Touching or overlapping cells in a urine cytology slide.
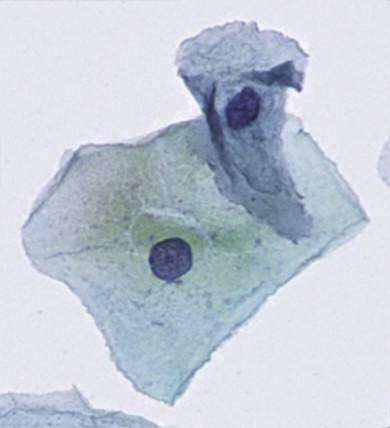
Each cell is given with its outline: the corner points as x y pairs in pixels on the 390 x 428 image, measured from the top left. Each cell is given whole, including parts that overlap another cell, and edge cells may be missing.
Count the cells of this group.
Cells identified: 2 superficial squamous cells.
1. Superficial squamous cell: [207 27 197 36 185 39 177 57 178 75 191 88 201 106 201 114 189 128 187 148 190 153 199 155 209 163 220 191 228 199 249 209 257 223 271 226 287 241 300 244 313 236 318 223 313 210 306 206 306 197 300 193 292 178 285 154 285 141 281 135 289 121 286 110 288 90 293 88 302 91 310 55 284 30 262 30 254 20 246 24 231 21 222 26]
2. Superficial squamous cell: [290 111 241 107 214 108 204 111 192 120 165 124 136 137 115 142 83 143 74 150 65 149 58 158 56 174 42 186 29 209 22 241 34 270 41 276 67 285 103 337 113 365 147 398 175 407 195 376 209 365 215 351 241 332 271 294 308 267 354 240 369 224 369 218 356 191 338 171 337 164 322 153 304 133 301 122]